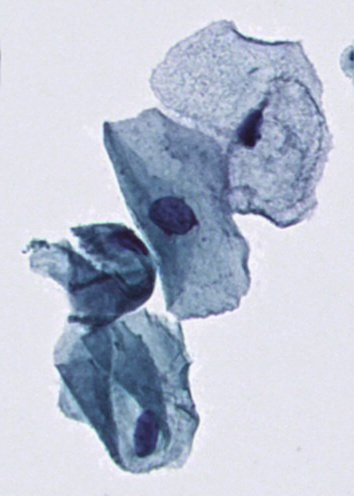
ThinPrep urine specimen, Pap stain; focal planes merged into one sharp picture.
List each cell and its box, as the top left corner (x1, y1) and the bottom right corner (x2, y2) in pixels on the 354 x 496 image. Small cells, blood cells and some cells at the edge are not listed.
Superficial squamous cells: x1=149, y1=20, x2=333, y2=228; x1=103, y1=108, x2=251, y2=318; x1=53, y1=308, x2=199, y2=474
3 superficial squamous cells.